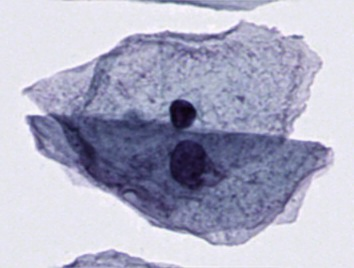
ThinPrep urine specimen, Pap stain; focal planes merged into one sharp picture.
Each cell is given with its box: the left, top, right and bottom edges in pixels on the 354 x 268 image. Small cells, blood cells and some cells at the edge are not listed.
Superficial squamous cell at left=23, top=22, right=323, bottom=193
Superficial squamous cell at left=85, top=122, right=335, bottom=246
2 superficial squamous cells.